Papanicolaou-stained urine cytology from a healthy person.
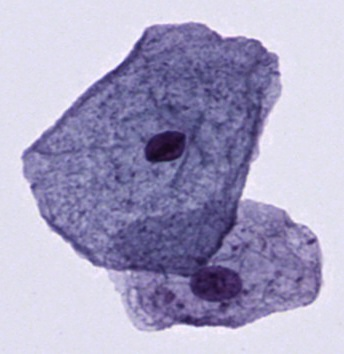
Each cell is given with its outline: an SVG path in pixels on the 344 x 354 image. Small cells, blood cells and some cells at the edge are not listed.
Superficial squamous epithelial cell at d="M261 42L249 37H222L202 23L153 25L145 30L125 60L114 71L91 86L54 125L42 133L36 143L24 151L22 171L38 203L42 219L52 230L64 237L79 256L99 267L188 275L210 261L234 225L248 169L260 152V135L264 131L268 113L282 93L278 57Z"
Superficial squamous epithelial cell at d="M318 238L310 228L292 221L283 209L224 193L198 211L156 215L136 221L122 231L106 255V267L128 319L141 331L157 333L174 325L236 329L278 311L305 307L316 300L324 281V255Z"
In this view: 2 superficial squamous cells.